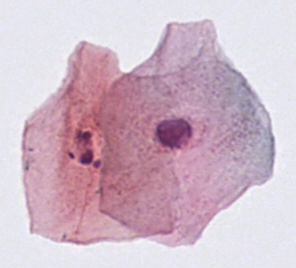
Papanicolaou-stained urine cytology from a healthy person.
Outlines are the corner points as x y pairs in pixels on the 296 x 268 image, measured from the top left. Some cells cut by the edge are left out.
Superficial squamous cell at [210 20 170 22 165 25 160 42 149 59 128 74 117 75 94 105 94 122 100 134 98 209 130 237 148 238 168 248 181 248 196 243 217 213 238 200 250 187 268 181 274 172 276 146 270 114 246 78 221 49 216 38 216 27]
Superficial squamous cell at [82 42 71 52 60 88 24 122 22 185 30 230 52 242 91 246 96 242 128 242 136 238 164 238 171 233 176 221 180 194 176 160 184 134 180 127 166 118 160 92 152 82 132 72 122 74 120 62 111 49]
2 superficial squamous cells.